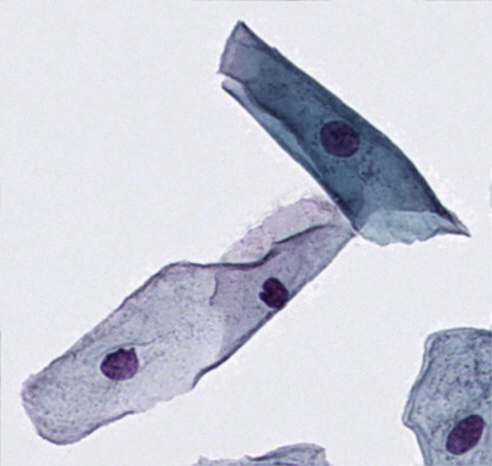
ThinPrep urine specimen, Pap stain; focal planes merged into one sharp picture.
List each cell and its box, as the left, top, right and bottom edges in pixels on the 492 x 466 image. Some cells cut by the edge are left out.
Superficial squamous cells: left=218, top=21, right=470, bottom=245; left=211, top=196, right=379, bottom=363; left=18, top=263, right=246, bottom=448
Cells identified: 3 superficial squamous cells.